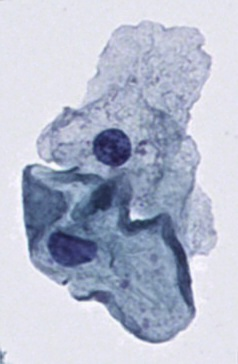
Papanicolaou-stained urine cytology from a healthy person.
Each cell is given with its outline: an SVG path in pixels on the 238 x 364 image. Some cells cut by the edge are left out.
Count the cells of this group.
In this view: 2 superficial squamous cells.
1. Superficial squamous epithelial cell: d="M125 24L117 28L104 45L95 76L89 82L80 105L77 108L70 105L62 106L58 115L43 126L37 138V151L43 160L58 162L74 173L95 175L110 185L118 203L130 207L142 218L154 219L164 214H173L179 246L189 257L209 256L218 248L221 237L214 231L211 196L197 183L201 153L195 140L188 134V124L193 116L195 102L210 79L212 56L200 49L202 37L194 29H170L158 20H143L136 26Z"
2. Superficial squamous epithelial cell: d="M27 167L23 172V205L29 257L34 267L55 282L67 286L75 299L81 302L91 300L101 303L126 331L143 342L164 344L185 330L195 316L193 276L189 256L179 240L175 224L165 216L143 220L133 218L129 213L131 191L126 180L120 176L102 180L90 174L51 170L39 164Z"